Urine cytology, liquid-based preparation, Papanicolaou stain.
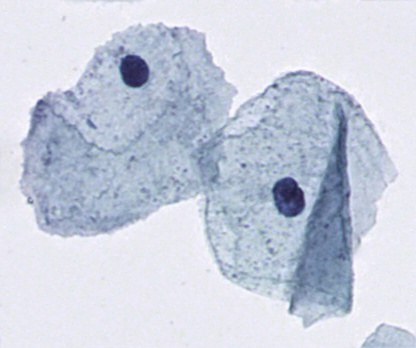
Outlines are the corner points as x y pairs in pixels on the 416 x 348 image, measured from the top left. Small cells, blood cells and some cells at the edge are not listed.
1. Superficial squamous cell: [203 33 182 26 172 28 163 24 126 28 115 33 99 47 84 70 80 82 72 89 50 92 36 102 30 115 30 128 22 143 24 168 20 189 33 206 36 223 41 231 57 236 95 236 116 232 150 216 162 206 190 200 211 186 218 175 224 146 224 130 236 90 226 82 224 73 214 64]
2. Superficial squamous cell: [292 70 278 76 258 97 244 102 214 136 201 143 194 151 194 164 204 192 200 203 204 235 220 273 240 288 286 303 296 318 310 326 319 320 349 314 354 291 354 254 361 238 374 224 376 202 387 185 396 178 396 169 372 123 350 94 320 75 308 70]
Cells identified: 2 superficial squamous cells.